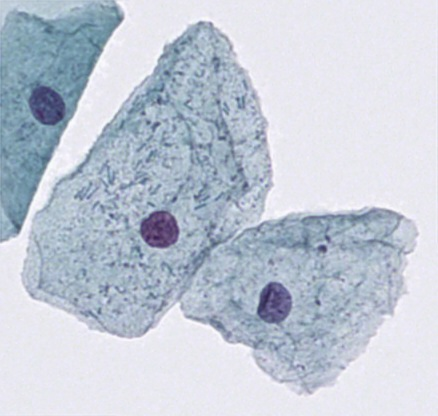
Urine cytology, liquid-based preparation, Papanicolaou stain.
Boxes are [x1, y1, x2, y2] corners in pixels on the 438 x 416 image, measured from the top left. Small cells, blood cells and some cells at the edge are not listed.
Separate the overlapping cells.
Cells identified: 2 superficial squamous cells.
Superficial squamous cells: [21, 22, 273, 338]; [179, 208, 417, 394]